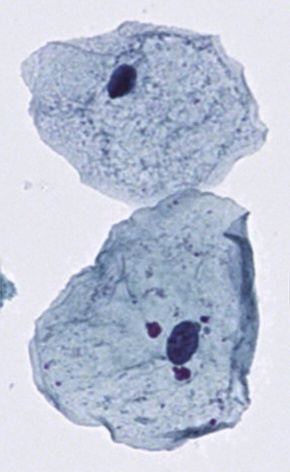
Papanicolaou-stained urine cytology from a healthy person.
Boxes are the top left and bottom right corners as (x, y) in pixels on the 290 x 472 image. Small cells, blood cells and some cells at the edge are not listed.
Superficial squamous cells: (21, 20), (267, 214); (29, 188), (259, 450)
In this view: 2 superficial squamous cells.